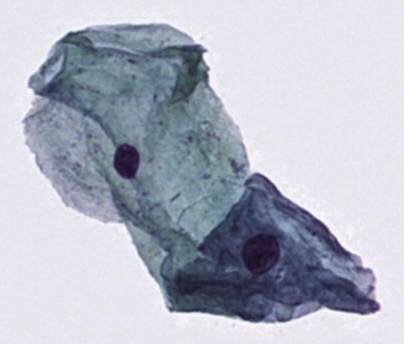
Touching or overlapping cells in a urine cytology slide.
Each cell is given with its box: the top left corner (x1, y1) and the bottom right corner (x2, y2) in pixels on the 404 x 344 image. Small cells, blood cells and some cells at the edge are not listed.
1. Superficial squamous cell: x1=24, y1=24, x2=250, y2=244
2. Superficial squamous cell: x1=156, y1=174, x2=380, y2=324
Cells identified: 2 superficial squamous cells.